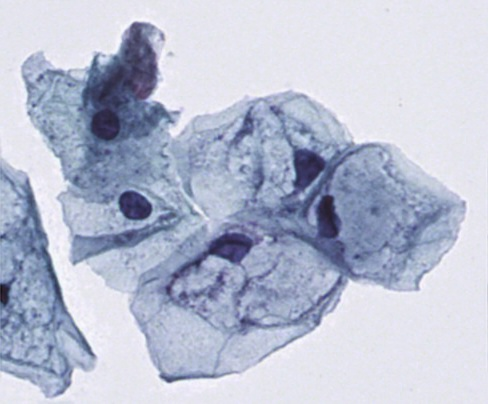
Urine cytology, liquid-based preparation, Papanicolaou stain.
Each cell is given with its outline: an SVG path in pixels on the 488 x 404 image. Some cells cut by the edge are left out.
1. Superficial squamous cell: d="M150 46L143 49L141 63L120 51L116 56L96 54L91 65L73 70L52 67L40 52L33 53L22 64L28 118L62 164V176L69 188L85 200L106 204L123 193L144 189L160 162L169 157L172 146L169 128L178 118L162 104L148 99L158 79L156 53Z"
2. Superficial squamous cell: d="M351 133L339 121L337 113L330 105L304 94L293 92L266 97L250 95L220 113L195 117L172 139L168 152L176 165L180 183L203 213L221 222L246 224L276 233L297 234L308 226L315 197L329 181L337 161L350 148Z"
3. Superficial squamous cell: d="M169 138L153 140L130 137L114 143L76 172L69 180L68 188L58 198L64 223L71 235L68 252L70 261L88 264L113 290L130 294L148 282H164L198 256L206 245L207 224L186 194Z"
4. Superficial squamous cell: d="M244 214L245 218L272 233L293 232L308 239L330 264L360 284H376L391 290L414 292L418 290L423 276L454 246L458 229L466 214V206L456 194L424 174L396 147L385 142H366L351 146L332 162L313 198L303 210L274 214L249 211Z"
5. Superficial squamous cell: d="M336 240L321 238L287 218L257 210L244 211L223 222H204L185 233L160 264L151 267L141 276L128 298V308L144 332L148 354L158 374L168 382L239 374L278 348L313 330L323 315L338 304L348 284L346 259Z"
5 superficial squamous cells.